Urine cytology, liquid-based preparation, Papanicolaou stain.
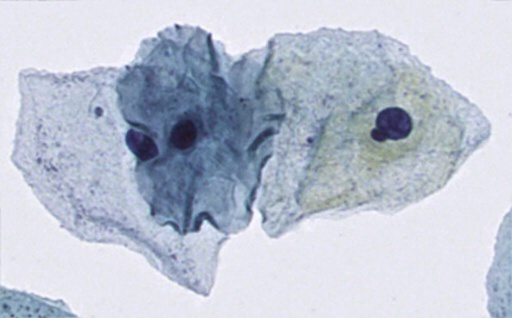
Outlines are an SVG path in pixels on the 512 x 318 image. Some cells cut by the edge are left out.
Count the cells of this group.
Cells identified: 2 superficial squamous cells.
- d="M489 122L477 106L431 74L429 67L418 61L402 41L370 29L345 31L324 27L301 35L276 34L266 46L244 53L230 73L228 90L222 105L226 121L246 133L241 155L256 181L254 202L260 215V225L265 234L272 237H280L306 217L320 213L341 215L371 210L389 215L440 191L462 163L489 139Z": superficial squamous cell
- d="M23 70L18 76L22 103L14 135L12 163L20 169L43 206L64 228L78 238L92 243L122 245L141 253L166 276L206 297L214 285L220 249L230 235L239 233L251 223L258 168L271 148V131L261 123L252 97L234 83L226 67L218 66L202 53L190 51L164 39H154L149 55L138 58L126 67H96L72 73Z": superficial squamous cell